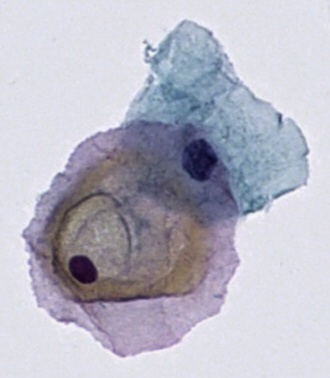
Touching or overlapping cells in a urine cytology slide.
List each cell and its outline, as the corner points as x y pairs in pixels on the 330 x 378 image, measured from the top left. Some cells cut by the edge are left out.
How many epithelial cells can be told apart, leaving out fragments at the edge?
2 superficial squamous cells.
Superficial squamous cell at [179 23 147 57 153 77 132 101 119 132 121 173 131 187 165 209 187 213 203 225 235 223 239 217 263 211 273 200 306 183 309 177 307 141 294 121 254 96 241 83 231 61 209 29 192 21]
Superficial squamous cell at [183 129 142 123 125 125 93 135 77 147 67 163 67 169 53 179 49 191 37 199 35 217 23 229 24 241 29 249 29 274 35 299 40 307 61 323 71 323 89 331 102 346 121 357 171 347 183 339 199 321 219 312 225 302 230 279 239 266 239 255 235 249 235 223 238 219 235 201 214 163]